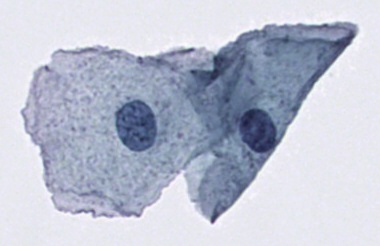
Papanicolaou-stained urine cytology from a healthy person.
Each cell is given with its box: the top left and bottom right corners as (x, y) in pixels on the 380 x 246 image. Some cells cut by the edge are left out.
Superficial squamous cells: (184, 23), (358, 222); (22, 45), (242, 217)
2 superficial squamous cells.